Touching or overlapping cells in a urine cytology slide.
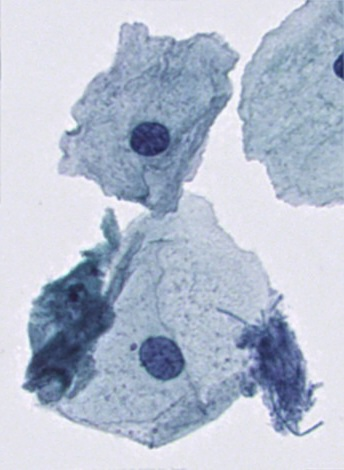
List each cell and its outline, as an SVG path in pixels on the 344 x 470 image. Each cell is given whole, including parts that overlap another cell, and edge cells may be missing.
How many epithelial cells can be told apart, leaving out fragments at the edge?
Cells identified: 3 superficial squamous cells.
- d="M126 23L120 27V43L115 61L108 71L91 80L72 109V116L78 125L61 136L62 156L58 171L63 175L88 177L96 182L107 196L134 201L144 205L151 213L167 215L176 209L184 193V186L196 175L208 142V131L232 95L229 76L238 62V55L223 37L216 33H200L178 41L166 35H153L142 23Z": superficial squamous cell
- d="M116 241H105L96 246L80 265L49 283L32 305L28 335L34 354L22 387L34 394L42 405H51L86 373L94 345L112 324L114 313L107 299L104 280L116 256Z": superficial squamous cell
- d="M202 195L188 193L181 197L171 211H150L132 222L120 240L116 262L104 291L88 303L80 320L69 332L34 355V361L42 374L30 391L40 406L52 409L67 420L90 429L135 441L145 447H161L188 436L221 416L241 396L248 397L260 391V378L255 369L249 368L266 349L271 324L274 322L284 323L280 312V295L272 288L257 255L237 246L220 227L214 207Z": superficial squamous cell